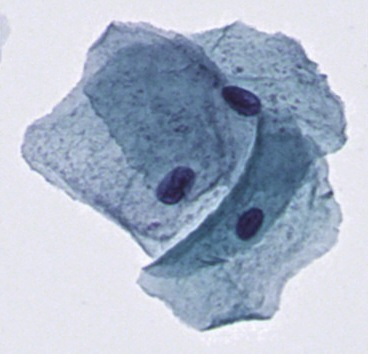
Touching or overlapping cells in a urine cytology slide.
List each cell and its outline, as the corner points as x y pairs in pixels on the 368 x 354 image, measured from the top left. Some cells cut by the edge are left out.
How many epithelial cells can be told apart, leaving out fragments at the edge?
In this view: 4 superficial squamous cells.
1. Superficial squamous epithelial cell: [163 38 149 60 153 97 166 120 194 146 203 167 238 208 244 208 255 193 266 199 293 194 316 165 338 154 349 142 350 133 344 100 326 83 322 68 311 59 302 42 289 37 274 36 261 29 230 24 197 35]
2. Superficial squamous epithelial cell: [111 22 84 54 82 81 88 100 103 121 139 187 153 204 164 210 182 210 198 204 205 198 194 200 228 180 239 162 240 138 235 91 221 68 218 57 207 45 143 21]
3. Superficial squamous epithelial cell: [173 41 137 42 115 52 102 68 82 80 49 113 27 129 31 177 51 192 123 229 145 256 157 262 172 259 193 243 218 216 231 191 228 137 216 86 195 51 187 45]
4. Superficial squamous epithelial cell: [277 109 268 108 259 114 253 153 224 203 210 217 147 265 139 283 146 293 179 322 200 334 211 334 232 326 254 325 276 317 291 280 328 254 342 236 342 212 331 183 322 144 312 132]